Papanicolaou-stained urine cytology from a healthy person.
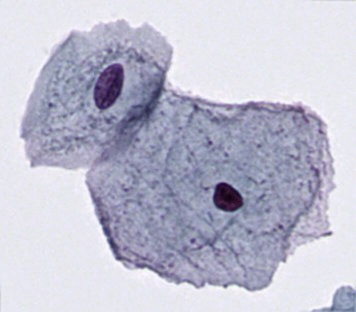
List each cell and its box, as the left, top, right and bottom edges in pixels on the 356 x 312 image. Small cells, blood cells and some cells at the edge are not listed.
Superficial squamous cells: left=20, top=20, right=172, bottom=170; left=86, top=86, right=334, bottom=290
Cells identified: 2 superficial squamous cells.